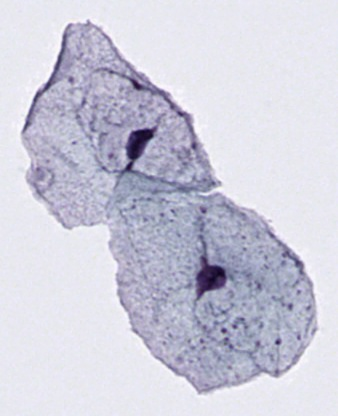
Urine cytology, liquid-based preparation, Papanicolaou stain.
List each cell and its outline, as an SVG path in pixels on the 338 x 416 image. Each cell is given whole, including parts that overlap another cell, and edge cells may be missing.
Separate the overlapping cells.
In this view: 2 superficial squamous cells.
1. Superficial squamous cell: d="M63 30L61 50L55 69L46 83L37 90L21 134V141L31 158V166L27 170V182L31 192L56 221L65 228L109 224L124 218L148 201L173 194H209L218 189L217 176L195 133L191 115L181 110L169 94L149 82L133 64L124 59L108 35L90 22H73Z"
2. Superficial squamous cell: d="M120 174L113 188L107 213L109 248L117 262L118 300L129 316L132 330L144 342L147 350L160 363L189 381L201 394L240 386L263 374L274 378L285 376L299 362L317 330L315 290L300 257L275 236L266 220L255 210L238 206L221 191L203 195L143 172L129 170Z"